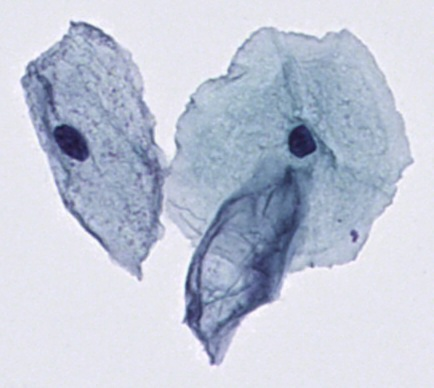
ThinPrep urine specimen, Pap stain; focal planes merged into one sharp picture.
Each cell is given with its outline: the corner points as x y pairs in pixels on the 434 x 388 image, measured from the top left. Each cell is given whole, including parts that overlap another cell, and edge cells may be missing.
Superficial squamous epithelial cell at [75 22 62 39 29 64 23 74 21 88 31 122 49 158 66 209 118 265 141 280 146 256 165 234 161 223 167 158 155 140 155 119 143 102 143 80 131 55 98 27 87 22]
Superficial squamous epithelial cell at [347 30 315 38 300 32 280 32 267 26 258 29 238 49 223 77 212 78 195 90 187 108 177 120 175 156 163 177 163 214 187 240 199 248 212 249 254 278 277 278 289 272 346 264 356 259 371 232 374 219 395 197 399 177 413 160 403 118 395 108 393 94 387 86 385 76 366 47]
Superficial squamous epithelial cell at [305 131 298 133 294 149 267 152 257 159 243 184 220 206 189 264 185 280 185 322 202 343 212 364 219 364 224 358 236 328 243 318 256 308 271 304 279 298 285 274 292 270 303 252 307 241 305 226 311 209 315 176 327 160 326 150]
Cells identified: 3 superficial squamous cells.